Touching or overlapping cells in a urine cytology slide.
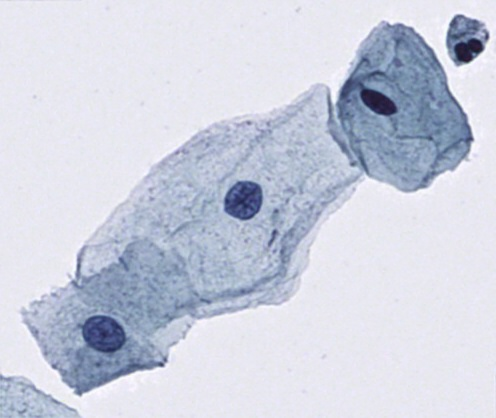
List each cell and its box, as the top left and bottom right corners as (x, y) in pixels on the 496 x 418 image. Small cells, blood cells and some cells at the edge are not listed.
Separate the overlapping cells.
In this view: 3 superficial squamous cells.
1. Superficial squamous epithelial cell: (330, 23), (472, 193)
2. Superficial squamous epithelial cell: (76, 83), (366, 331)
3. Superficial squamous epithelial cell: (22, 241), (200, 393)